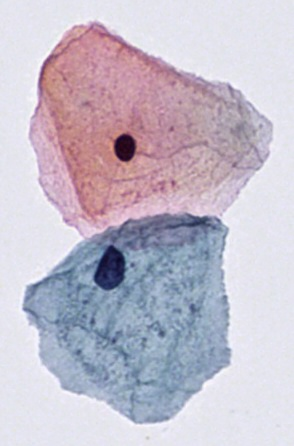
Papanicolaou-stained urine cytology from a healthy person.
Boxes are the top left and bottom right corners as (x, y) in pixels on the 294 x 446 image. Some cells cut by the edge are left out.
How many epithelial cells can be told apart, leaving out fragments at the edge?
Cells identified: 2 superficial squamous cells.
1. Superficial squamous epithelial cell: (29, 21), (273, 249)
2. Superficial squamous epithelial cell: (23, 213), (231, 425)